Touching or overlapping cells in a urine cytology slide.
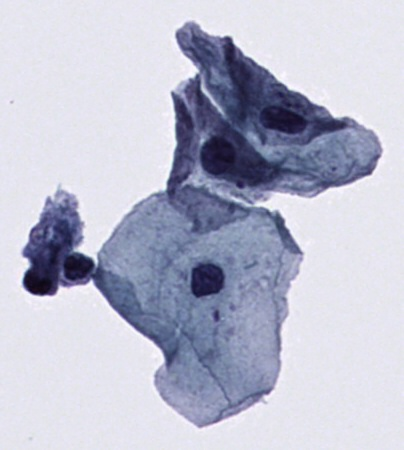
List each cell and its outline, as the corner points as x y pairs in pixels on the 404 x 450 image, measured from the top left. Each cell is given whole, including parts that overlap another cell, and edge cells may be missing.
Superficial squamous cell at [177 31 176 41 182 53 200 70 198 84 209 102 207 105 196 106 193 114 197 127 206 139 202 150 202 162 212 175 233 185 262 191 267 195 287 193 299 197 314 197 326 189 360 180 374 171 382 155 380 140 374 132 349 117 330 115 324 107 311 103 284 86 272 73 245 56 230 38 209 35 194 21 184 23]
Superficial squamous cell at [192 77 176 85 172 92 176 111 176 148 166 184 166 196 171 206 196 233 207 235 230 223 236 223 249 210 269 198 278 185 278 169 260 154 242 131 222 116 217 106 210 101 202 79]
Superficial squamous cell at [178 185 166 193 146 196 120 221 99 249 94 283 114 310 141 334 152 339 164 353 166 361 154 377 154 385 160 396 196 427 208 427 244 411 268 395 276 385 280 373 280 332 290 310 288 288 300 271 302 251 278 211 260 205 244 205 212 187]
In this view: 3 superficial squamous cells.